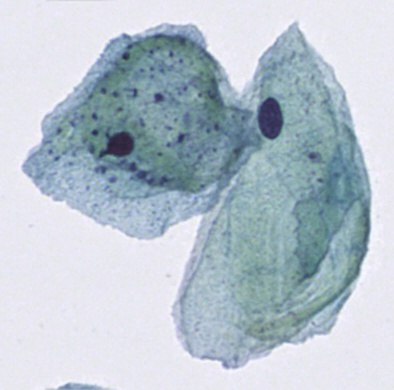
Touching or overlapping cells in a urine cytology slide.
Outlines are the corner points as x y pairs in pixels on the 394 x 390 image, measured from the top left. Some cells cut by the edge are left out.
- [193 25 157 25 138 35 116 37 105 47 81 85 46 116 41 124 43 139 31 150 23 163 23 173 41 192 101 224 116 227 137 239 155 239 164 234 171 225 206 213 221 202 224 188 257 148 260 136 253 113 240 105 226 72 209 53 203 33]: superficial squamous epithelial cell
- [297 25 290 26 263 53 255 76 241 97 224 103 219 110 219 125 225 135 225 144 217 165 217 204 203 216 199 224 197 239 188 257 177 299 171 310 177 338 183 347 194 357 219 361 229 369 237 369 252 359 267 356 281 343 303 343 313 336 325 335 331 331 341 307 351 297 359 280 361 265 369 245 371 188 365 161 355 137 347 98 332 69 309 47]: superficial squamous epithelial cell
Cells identified: 2 superficial squamous cells.